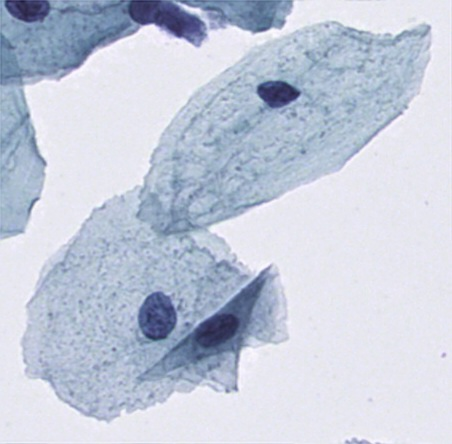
Touching or overlapping cells in a urine cytology slide.
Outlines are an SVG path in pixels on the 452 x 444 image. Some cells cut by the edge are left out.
1. Superficial squamous epithelial cell: d="M128 2L132 18L139 24H154L164 32L184 38L196 46H202L206 41V28L201 21L171 1Z"
2. Superficial squamous epithelial cell: d="M429 26L420 24L400 34H374L346 28L337 22H321L253 47L232 68L224 70L193 93L160 136L158 145L150 156V168L144 180L140 201L142 220L158 234L166 236L199 230L236 218L250 208L270 202L290 189L336 172L384 126L400 116L418 94L430 60L432 31Z"
3. Superficial squamous epithelial cell: d="M144 190H132L114 196L97 207L72 240L46 262L34 296L26 307L28 326L22 339L26 376L50 382L62 401L84 415L104 422H112L127 412L146 410L166 401L176 392L187 393L200 384H206L218 392L232 394L238 388L239 352L247 346L282 344L288 338L286 297L277 267L270 266L258 273L252 272L231 251L223 238L206 228L194 225L180 207L166 204Z"
Cells identified: 3 superficial squamous cells.